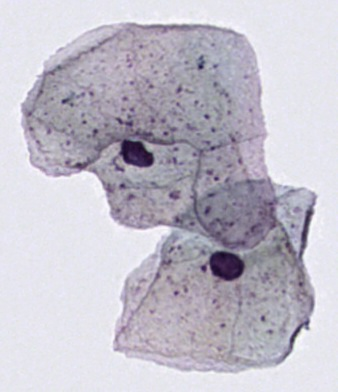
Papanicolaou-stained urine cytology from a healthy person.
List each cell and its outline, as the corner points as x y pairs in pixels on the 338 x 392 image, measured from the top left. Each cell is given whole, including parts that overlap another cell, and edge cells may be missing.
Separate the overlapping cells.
In this view: 2 superficial squamous cells.
Superficial squamous cell at [48 59 42 75 21 106 21 121 29 147 29 159 37 170 49 176 72 176 91 170 105 189 112 218 126 228 146 230 156 226 198 230 231 250 249 250 272 231 275 226 275 207 279 189 267 176 263 151 267 140 267 128 261 110 259 66 253 48 245 36 229 28 207 24 143 26 123 22 93 28]
Superficial squamous cell at [314 192 306 188 279 186 266 176 239 178 203 189 195 200 192 224 186 228 175 228 164 235 157 250 125 278 121 292 123 308 115 324 114 350 134 359 147 360 159 366 186 372 240 374 245 370 272 368 282 363 293 352 295 338 308 326 315 309 315 292 303 262 307 233 317 200]